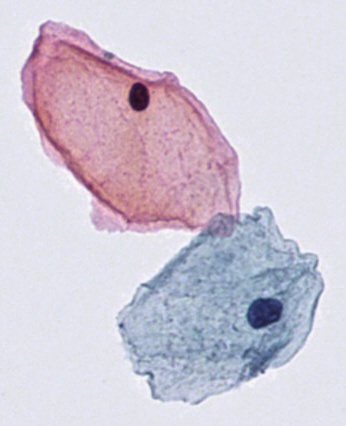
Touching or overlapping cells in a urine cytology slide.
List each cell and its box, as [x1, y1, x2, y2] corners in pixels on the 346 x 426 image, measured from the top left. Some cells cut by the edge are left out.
Superficial squamous cell at [21, 21, 241, 239]
Superficial squamous cell at [117, 207, 325, 405]
In this view: 2 superficial squamous cells.